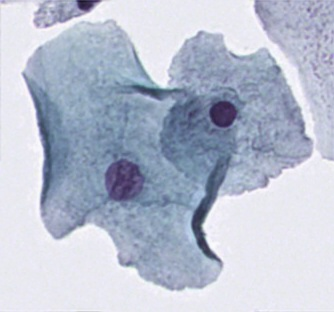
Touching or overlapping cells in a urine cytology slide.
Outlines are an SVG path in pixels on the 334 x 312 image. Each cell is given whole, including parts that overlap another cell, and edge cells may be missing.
- d="M202 31L184 43L170 65L171 106L161 126V152L178 171L213 195L240 196L268 186L283 170H289L306 161L313 150V143L305 133L303 113L274 55L263 48L247 56H237L225 48V42L219 33Z": superficial squamous cell
- d="M81 22L55 40L37 48L23 68L24 80L37 114L39 138L43 144L41 218L45 227L53 237L63 238L79 226L97 224L107 230L115 240L119 262L137 269L147 281L171 290L203 288L216 279L223 270L222 259L209 248L205 235V220L220 194L233 160L235 140L231 125L211 100L175 88L164 90L155 84L137 58L133 42L115 20Z": superficial squamous cell
In this view: 2 superficial squamous cells.